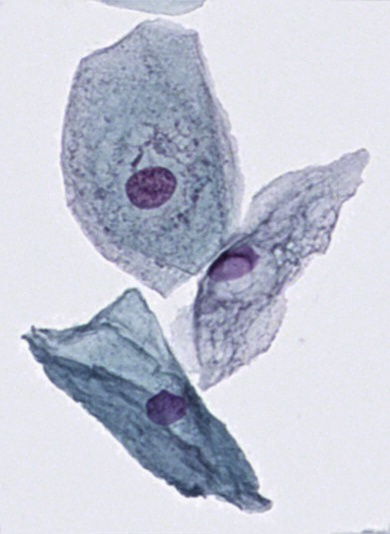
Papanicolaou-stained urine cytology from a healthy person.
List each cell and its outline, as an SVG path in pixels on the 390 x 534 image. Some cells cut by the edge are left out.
Superficial squamous cell at d="M155 19L137 25L115 44L87 55L79 63L65 109L61 133V171L65 202L81 231L97 251L142 284L162 295H169L174 288L205 269L221 251L240 238L245 181L239 168L237 143L231 135L229 117L215 97L200 37L192 29L177 26L167 19Z"
Superficial squamous cell at d="M365 149L349 153L334 163L291 171L275 178L256 192L249 203L247 217L239 235L202 273L197 282L193 305L185 315L193 347V364L201 386L215 385L270 348L283 323L287 307L283 295L290 284L301 276L310 259L324 253L329 247L339 210L354 195L361 183V172L369 161V154Z"
Superficial squamous cell at d="M26 333L30 350L50 381L77 401L85 411L99 419L122 442L130 456L147 471L185 497H217L249 513L271 511L273 503L261 495L254 469L225 425L210 412L205 401L192 387L188 374L169 347L161 323L140 288L132 287L124 292L117 301L85 325L65 329L35 327Z"
3 superficial squamous cells.